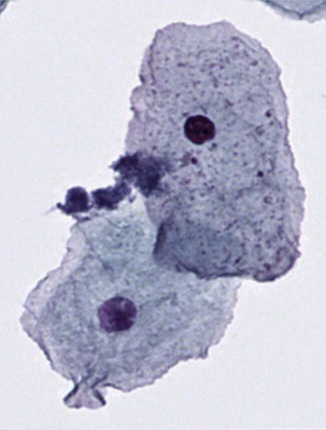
Papanicolaou-stained urine cytology from a healthy person.
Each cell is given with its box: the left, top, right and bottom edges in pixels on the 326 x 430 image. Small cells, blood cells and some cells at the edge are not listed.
Superficial squamous cells: left=113, top=21, right=305, bottom=283; left=21, top=189, right=255, bottom=409
Cells identified: 2 superficial squamous cells.